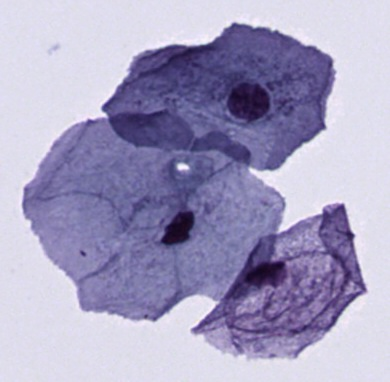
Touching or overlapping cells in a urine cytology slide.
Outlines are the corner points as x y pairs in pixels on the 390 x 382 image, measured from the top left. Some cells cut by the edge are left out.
1. Superficial squamous epithelial cell: [333 59 318 48 303 45 288 35 265 27 234 23 207 45 169 45 139 53 133 58 125 79 103 109 118 136 139 147 167 149 177 159 191 161 201 153 212 151 223 153 260 171 273 171 295 149 325 129 325 107 335 80]
2. Superficial squamous epithelial cell: [44 145 34 171 19 196 22 217 45 254 72 282 80 296 83 310 120 312 130 320 142 321 165 314 181 300 212 294 229 297 229 306 236 306 248 301 263 284 274 255 286 196 277 184 266 181 257 174 244 147 232 136 208 135 189 128 175 113 142 108 105 112 73 121 59 129]
3. Superficial squamous epithelial cell: [344 206 333 203 318 217 303 219 287 231 260 241 251 251 247 263 224 298 207 317 195 325 193 334 227 355 253 359 295 359 300 352 321 340 341 313 367 290]
Cells identified: 3 superficial squamous cells.